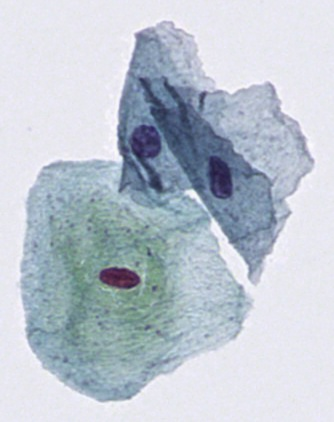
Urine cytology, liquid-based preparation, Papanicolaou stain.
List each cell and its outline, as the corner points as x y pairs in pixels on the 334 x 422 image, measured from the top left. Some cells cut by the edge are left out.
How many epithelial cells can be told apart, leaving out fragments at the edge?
In this view: 3 superficial squamous cells.
1. Superficial squamous cell: [170 20 134 31 118 115 121 185 130 196 153 204 187 198 204 183 221 177 232 153 229 136 223 124 228 96 201 63 197 34]
2. Superficial squamous cell: [166 73 154 79 150 85 151 112 157 131 174 155 190 187 203 199 210 214 247 266 248 279 251 283 257 283 278 233 291 216 287 199 295 193 301 179 315 163 309 153 305 136 299 123 281 111 281 101 275 87 269 83 259 83 234 93 218 89 201 91 175 74]
3. Superficial squamous cell: [49 163 41 169 27 195 27 227 21 259 21 297 25 308 27 340 41 364 57 379 75 391 98 401 124 401 138 394 151 379 175 371 181 363 200 353 220 348 241 333 253 301 225 263 209 213 197 199 185 193 168 193 160 190 139 166 131 161 117 163 90 159]